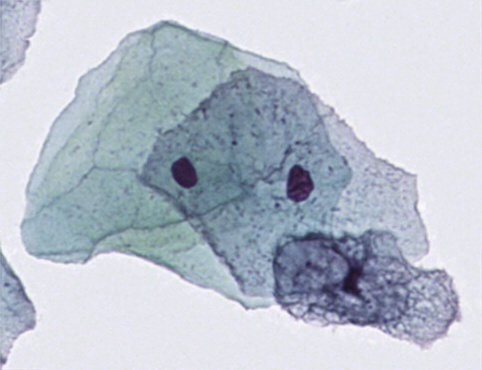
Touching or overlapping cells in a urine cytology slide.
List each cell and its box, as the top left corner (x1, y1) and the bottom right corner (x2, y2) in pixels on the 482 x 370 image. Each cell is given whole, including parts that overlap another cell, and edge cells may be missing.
1. Superficial squamous cell: x1=21, y1=21, x2=349, y2=307
2. Superficial squamous cell: x1=138, y1=70, x2=435, y2=307
3. Superficial squamous cell: x1=275, y1=231, x2=461, y2=349
Cells identified: 3 superficial squamous cells.